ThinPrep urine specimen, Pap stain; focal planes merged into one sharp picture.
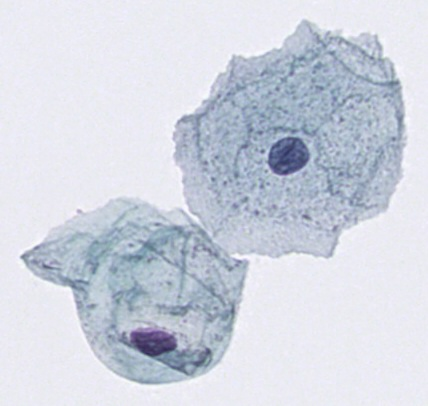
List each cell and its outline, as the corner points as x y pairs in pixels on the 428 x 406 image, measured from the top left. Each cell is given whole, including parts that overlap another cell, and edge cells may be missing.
Superficial squamous cell at [372 33 346 39 336 31 320 31 311 21 304 21 284 46 256 57 236 55 227 69 216 78 205 102 195 112 177 122 174 127 174 160 182 171 184 199 222 251 232 255 262 253 279 257 288 253 310 253 317 257 332 257 338 237 344 229 364 219 371 219 387 209 402 176 402 152 406 145 406 109 396 69]
Superficial squamous cell at [22 255 22 261 36 275 46 281 63 285 74 293 76 310 88 345 108 369 124 379 148 385 161 385 199 377 222 360 232 341 248 265 244 260 222 251 191 216 180 209 160 211 146 201 120 197 95 211 80 213 62 226 52 229 43 242]
Cells identified: 2 superficial squamous cells.